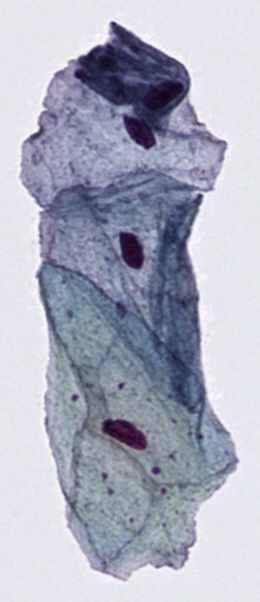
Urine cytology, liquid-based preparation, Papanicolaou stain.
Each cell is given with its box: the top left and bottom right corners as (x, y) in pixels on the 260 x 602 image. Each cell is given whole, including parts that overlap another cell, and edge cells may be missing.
Urothelial cell: (77, 20), (194, 129)
Superficial squamous cells: (20, 46), (228, 227); (34, 169), (205, 426); (37, 257), (238, 581)
3 superficial squamous cells and 1 urothelial cell.